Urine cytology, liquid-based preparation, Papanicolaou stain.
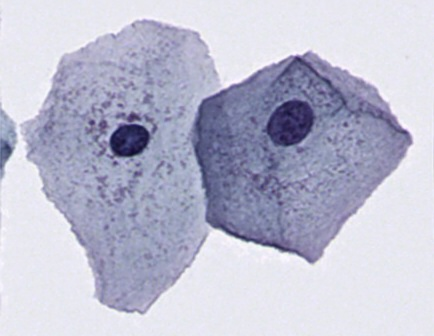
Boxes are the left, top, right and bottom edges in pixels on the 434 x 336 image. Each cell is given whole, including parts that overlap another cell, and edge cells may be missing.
- left=21, top=20, right=237, bottom=314: superficial squamous epithelial cell
- left=191, top=52, right=413, bottom=264: superficial squamous epithelial cell
Cells identified: 2 superficial squamous cells.